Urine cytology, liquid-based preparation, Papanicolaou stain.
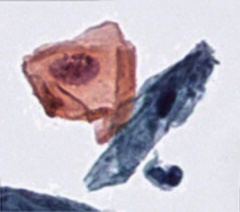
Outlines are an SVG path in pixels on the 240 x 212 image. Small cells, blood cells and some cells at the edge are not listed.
1. Superficial squamous epithelial cell: d="M111 20L91 26L70 40L42 44L30 52L20 66L24 78L49 117L90 123L100 144L112 140L117 130L135 115L138 106V52L135 46L125 39L119 25Z"
2. Superficial squamous epithelial cell: d="M214 46L200 42L184 59L149 78L141 92L119 108L112 143L86 175L85 184L89 192H99L128 182L157 143L173 127L185 125L205 97L207 81L220 64L214 56Z"
Cells identified: 2 superficial squamous cells.